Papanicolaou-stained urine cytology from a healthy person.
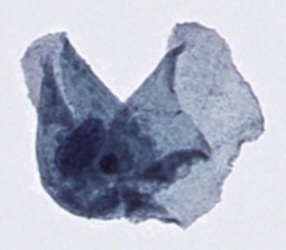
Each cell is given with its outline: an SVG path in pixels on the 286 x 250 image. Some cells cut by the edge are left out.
- d="M207 26L191 21L176 24L169 35V47L165 57L144 84L127 99L109 125L97 158L99 167L116 184L123 202V214L133 223L153 217L187 229L192 222L216 206L221 197L223 183L239 155V149L245 141L256 139L265 127L259 101L233 64L229 46L220 34Z": superficial squamous epithelial cell
- d="M44 35L29 46L21 60L29 99L37 110V162L41 183L48 194L70 213L90 219H118L127 213V185L138 179L161 177L166 173L167 165L149 133L80 58L69 37L64 33Z": superficial squamous epithelial cell
2 superficial squamous cells.